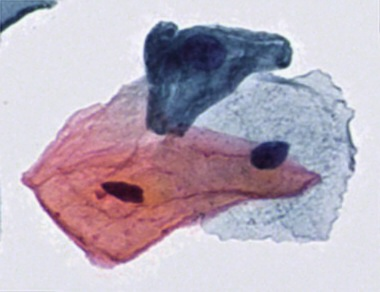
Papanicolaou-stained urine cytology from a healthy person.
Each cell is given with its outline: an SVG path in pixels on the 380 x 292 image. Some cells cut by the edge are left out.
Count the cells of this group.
3 superficial squamous cells.
Superficial squamous cell at d="M151 131L158 134H177L186 129L204 111L231 94L246 77L263 70H284L292 59L289 42L284 36L272 32H251L242 28L211 25L178 30L172 22L158 24L147 35L144 44V66L152 86L146 117Z"
Superficial squamous cell at d="M325 71L312 70L296 78H284L272 72H252L209 103L192 123L174 127L157 140L153 153L154 164L160 172L166 192L191 223L202 225L208 234L222 240L323 242L329 238L332 226L340 214L347 184L356 170L358 151L350 136L353 108L344 100L340 88Z"
Superficial squamous cell at d="M152 78L132 81L117 91L108 104H92L72 114L35 165L22 174V184L34 192L42 210L85 253L92 265L103 270L136 259L174 230L196 226L209 216L236 206L244 196V185L252 172L250 148L246 141L193 126L192 116L173 89L166 83Z"